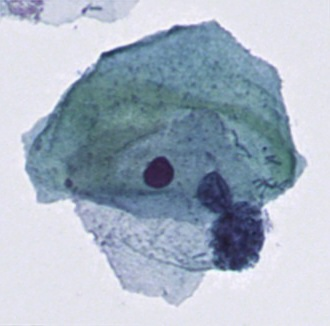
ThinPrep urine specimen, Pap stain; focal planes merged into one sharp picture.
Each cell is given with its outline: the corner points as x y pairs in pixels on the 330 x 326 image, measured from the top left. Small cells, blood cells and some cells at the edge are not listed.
Superficial squamous epithelial cell at [281 77 272 65 247 51 216 21 176 25 145 36 133 44 109 50 68 88 54 111 38 120 23 136 25 167 33 181 35 195 41 203 74 199 78 203 101 204 146 221 173 221 186 225 209 225 237 209 259 209 290 189 307 167 307 161 296 151 291 139 289 119 281 95]
Superficial squamous epithelial cell at [210 107 159 117 113 131 64 154 64 175 79 217 91 240 125 286 137 295 161 299 169 305 179 305 189 298 191 291 210 277 218 266 253 256 262 246 269 227 264 207 264 187 257 166 222 116]
2 superficial squamous cells.